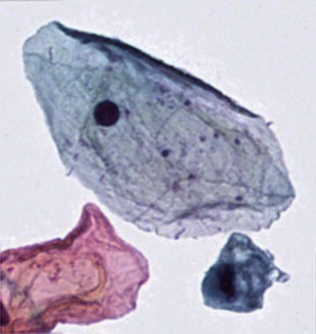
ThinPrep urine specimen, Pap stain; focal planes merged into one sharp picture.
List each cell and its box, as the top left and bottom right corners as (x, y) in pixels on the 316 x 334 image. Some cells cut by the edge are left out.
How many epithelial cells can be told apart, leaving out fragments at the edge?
Cells identified: 3 superficial squamous cells.
Superficial squamous epithelial cell at (22, 21), (296, 239)
Superficial squamous epithelial cell at (0, 203), (150, 333)
Superficial squamous epithelial cell at (200, 233), (288, 313)